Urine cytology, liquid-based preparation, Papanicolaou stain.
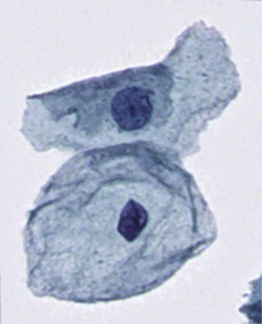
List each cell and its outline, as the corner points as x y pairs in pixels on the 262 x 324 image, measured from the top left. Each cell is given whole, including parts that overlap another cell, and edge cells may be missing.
- [230 44 219 30 199 22 182 31 177 36 177 45 153 65 114 72 33 94 27 101 28 114 22 123 26 137 41 152 59 148 62 153 74 151 79 155 88 155 93 162 95 174 141 179 162 169 177 167 181 164 181 158 199 150 199 135 206 130 208 123 221 116 239 95 241 77 237 66 230 60]: superficial squamous epithelial cell
- [192 175 178 160 151 144 114 144 85 150 62 165 40 190 23 228 23 248 27 254 27 282 31 292 35 296 47 296 65 302 96 304 127 300 146 294 170 279 185 262 205 252 217 236 217 224]: superficial squamous epithelial cell
2 superficial squamous cells.